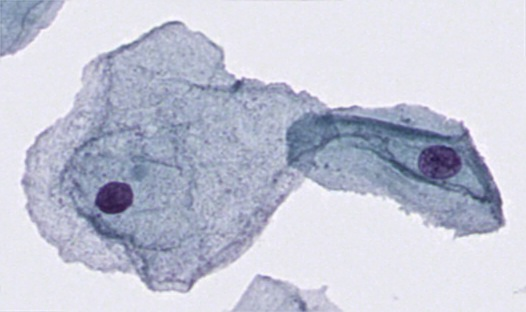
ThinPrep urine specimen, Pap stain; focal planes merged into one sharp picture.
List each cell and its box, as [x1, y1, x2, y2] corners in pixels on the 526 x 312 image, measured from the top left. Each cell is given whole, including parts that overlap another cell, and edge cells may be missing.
1. Superficial squamous epithelial cell: [21, 20, 331, 294]
2. Superficial squamous epithelial cell: [287, 104, 505, 236]
Cells identified: 2 superficial squamous cells.